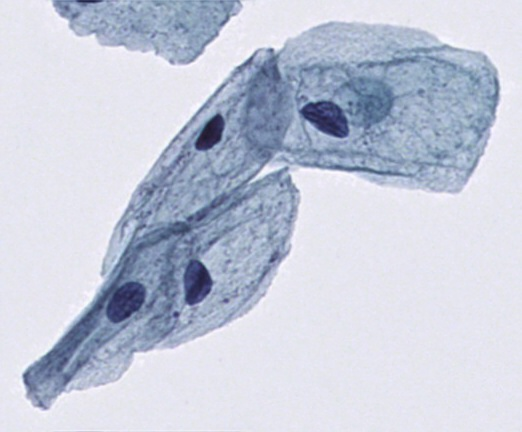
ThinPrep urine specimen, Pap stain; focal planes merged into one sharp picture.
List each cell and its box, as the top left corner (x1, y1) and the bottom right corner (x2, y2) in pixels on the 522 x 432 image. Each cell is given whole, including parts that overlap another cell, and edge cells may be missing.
Superficial squamous cells: x1=241, y1=22, x2=499, y2=194; x1=103, y1=48, x2=295, y2=276; x1=106, y1=170, x2=301, y2=352; x1=23, y1=228, x2=195, y2=410
In this view: 4 superficial squamous cells.